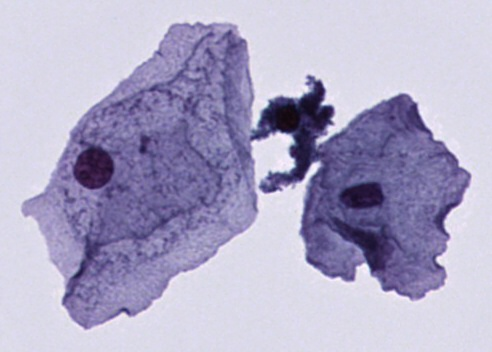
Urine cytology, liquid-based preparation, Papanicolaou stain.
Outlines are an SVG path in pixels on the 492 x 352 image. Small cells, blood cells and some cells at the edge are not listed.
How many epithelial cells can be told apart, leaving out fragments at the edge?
In this view: 2 superficial squamous cells.
1. Superficial squamous cell: d="M233 24L218 22L172 25L160 42L156 54L139 65L130 78L123 80L79 119L46 190L26 200L22 205L23 214L34 219L42 230L48 244V256L66 277L65 308L75 321L86 328H93L122 312L134 316L146 309L164 292L176 274L196 268L213 257L223 243L249 227L257 216L258 199L254 188V162L250 141L258 130L252 126L254 92L248 66V44Z"
2. Superficial squamous cell: d="M396 94L360 112L340 132L318 146L316 159L320 166L304 190L300 237L304 242V258L323 275L348 281L353 278L357 268L365 264L385 290L396 292L408 300H420L428 292L441 287L448 278L446 268L438 262L450 240L446 217L461 202L472 177L442 142L434 140L414 99L408 94Z"